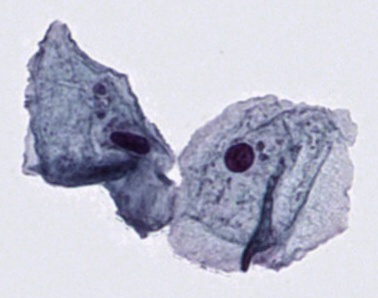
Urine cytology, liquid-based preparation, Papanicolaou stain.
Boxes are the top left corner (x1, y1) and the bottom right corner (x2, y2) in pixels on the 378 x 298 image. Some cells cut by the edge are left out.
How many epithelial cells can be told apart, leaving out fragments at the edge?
In this view: 3 superficial squamous cells.
Superficial squamous epithelial cell at x1=21, y1=21, x2=175, y2=220
Superficial squamous epithelial cell at x1=167, y1=95, x2=357, y2=273
Superficial squamous epithelial cell at x1=82, y1=155, x2=182, y2=239